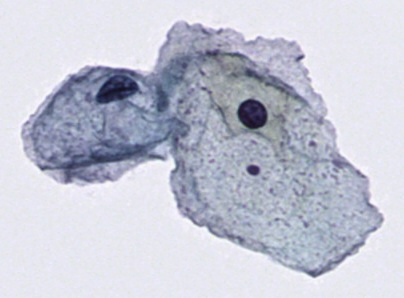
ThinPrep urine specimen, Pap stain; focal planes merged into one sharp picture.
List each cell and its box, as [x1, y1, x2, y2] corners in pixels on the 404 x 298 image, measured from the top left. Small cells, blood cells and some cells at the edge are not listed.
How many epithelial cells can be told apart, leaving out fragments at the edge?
Cells identified: 2 superficial squamous cells.
1. Superficial squamous cell: [20, 65, 186, 185]
2. Superficial squamous cell: [154, 21, 384, 277]